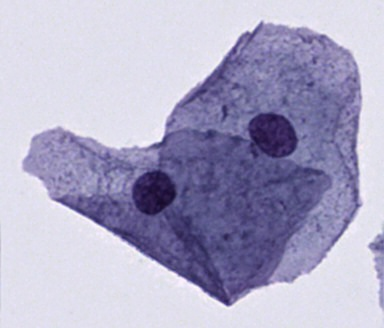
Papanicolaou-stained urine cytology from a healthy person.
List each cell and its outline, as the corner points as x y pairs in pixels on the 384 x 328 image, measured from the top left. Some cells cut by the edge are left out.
Superficial squamous epithelial cell at [304 26 294 28 263 22 252 32 241 35 220 66 207 79 193 87 168 114 165 137 160 144 162 170 174 182 178 192 172 210 176 228 205 253 222 274 243 276 253 286 261 286 274 280 293 282 314 269 344 234 362 206 356 153 356 136 362 108 358 66 354 56 347 49 338 46 332 38]
Superficial squamous epithelial cell at [24 162 25 170 46 184 46 190 53 200 112 230 124 242 132 244 178 275 188 278 222 304 234 304 250 290 276 280 288 242 308 218 320 192 315 178 305 170 260 154 241 138 196 128 171 131 160 143 143 148 112 148 90 138 75 136 64 128 53 128 33 139]
In this view: 2 superficial squamous cells.